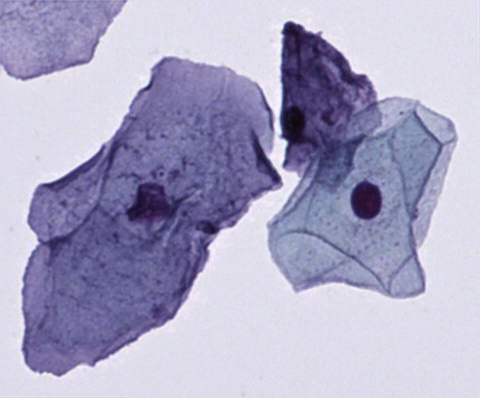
Urine cytology, liquid-based preparation, Papanicolaou stain.
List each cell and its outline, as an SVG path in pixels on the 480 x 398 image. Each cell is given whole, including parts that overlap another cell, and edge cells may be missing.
Superficial squamous epithelial cell at d="M286 22L282 28V131L288 146L283 169L298 174L305 183L332 195L352 172L353 156L357 149L381 127L378 94L366 74L351 71L348 59L335 45L308 32L302 25Z"
Superficial squamous epithelial cell at d="M252 79L226 67L196 63L180 57L160 59L152 69L150 83L134 97L116 135L93 158L60 180L43 183L35 189L30 199L28 227L42 243L30 255L22 285V313L26 323L22 353L31 370L64 375L72 367L96 364L146 331L169 321L186 301L194 279L208 263V247L215 236L223 229L238 223L255 198L282 187L281 175L274 169L270 159V150L274 143L273 111L262 89Z"
Superficial squamous epithelial cell at d="M449 118L416 99L388 97L355 119L350 135L326 145L314 169L297 184L285 205L268 223V249L272 260L296 291H305L324 283H345L358 289L376 291L392 299H411L419 296L426 286V273L417 251L428 235L432 213L440 200L446 181L448 162L458 143V133Z"
In this view: 3 superficial squamous cells.